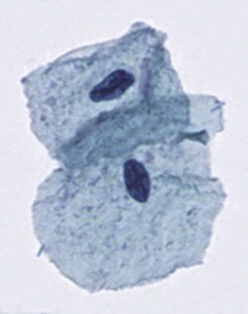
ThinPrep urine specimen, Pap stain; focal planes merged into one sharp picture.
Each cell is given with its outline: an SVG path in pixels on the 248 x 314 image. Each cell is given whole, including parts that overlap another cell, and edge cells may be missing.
1. Superficial squamous cell: d="M162 31L153 29L142 21L134 23L126 35L112 41L76 48L56 61L34 69L23 79L22 88L30 114L31 131L61 166L66 169H78L96 157H124L140 145L166 141L187 130L190 125V101L184 95L180 79L172 67V57L166 48V37Z"
2. Superficial squamous cell: d="M217 98L210 95H184L181 91L149 93L114 106L88 122L70 139L63 150L60 165L41 182L32 205L34 235L42 246L44 255L59 272L88 291L150 285L165 279L181 267H192L202 263L212 237L214 219L226 196L223 185L212 175L210 140L224 126V105Z"
Cells identified: 2 superficial squamous cells.